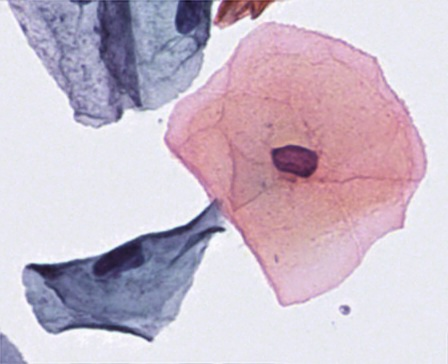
Papanicolaou-stained urine cytology from a healthy person.
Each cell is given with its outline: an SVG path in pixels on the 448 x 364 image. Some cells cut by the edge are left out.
Superficial squamous cell at d="M266 22L255 27L240 40L224 66L212 74L201 88L175 103L168 119L164 143L170 154L197 179L205 193L219 206L226 220L239 232L261 266L278 302L284 306H297L339 287L358 268L376 240L405 225L408 202L426 175L428 156L408 106L391 88L374 56L344 40L319 31Z"
Superficial squamous cell at d="M223 205L214 202L196 219L181 228L146 234L106 254L65 262L26 265L22 270L26 298L41 326L52 334L72 328H89L130 334L151 342L177 316L180 305L190 290L194 274L202 262L208 242L215 233L224 228L226 214Z"
Cells identified: 2 superficial squamous cells.